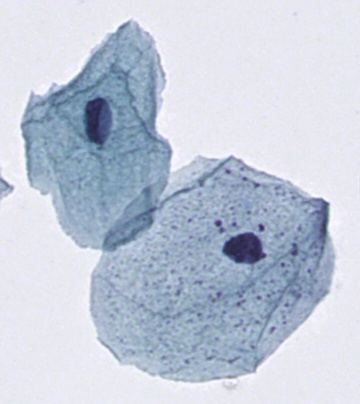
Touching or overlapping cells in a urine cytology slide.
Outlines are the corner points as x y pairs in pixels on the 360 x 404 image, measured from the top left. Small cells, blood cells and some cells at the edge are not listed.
1. Superficial squamous epithelial cell: [134 20 125 22 101 41 84 69 70 83 54 86 45 95 32 95 22 116 21 129 28 182 51 196 60 226 82 248 113 250 141 235 153 221 170 175 172 147 156 130 160 97 166 78 152 36]
2. Superficial squamous epithelial cell: [326 200 313 198 287 180 255 170 236 157 220 160 204 156 194 158 176 170 165 185 144 192 113 223 105 235 102 244 104 254 90 278 90 312 99 340 119 363 135 366 143 372 167 380 211 382 252 373 310 316 329 292 334 276 336 252 328 233 330 206]
Cells identified: 2 superficial squamous cells.